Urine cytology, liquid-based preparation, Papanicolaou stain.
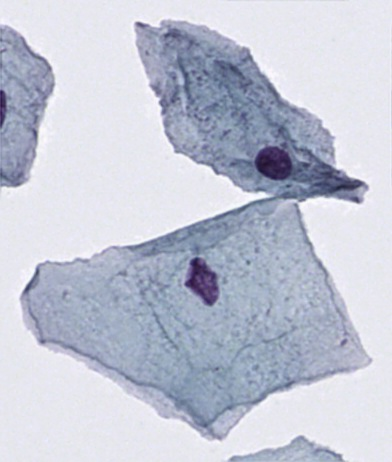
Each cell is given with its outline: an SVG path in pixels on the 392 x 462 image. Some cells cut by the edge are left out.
- d="M134 25L141 61L150 86L160 99L164 131L177 152L229 178L250 195L280 201L333 197L350 203L363 202L368 187L364 182L350 178L338 169L334 159V137L310 111L284 101L272 83L263 76L249 50L208 27L185 21L166 19L157 27L140 21Z": superficial squamous epithelial cell
- d="M372 363L350 320L344 299L311 245L299 206L285 199H264L248 203L240 209L196 221L162 237L136 245L104 249L89 259H75L63 263L44 261L36 267L34 277L20 297L24 324L42 346L82 361L92 371L102 374L145 401L158 415L190 423L209 441H224L233 426L256 403L271 393L318 383L340 373H352Z": superficial squamous epithelial cell
In this view: 2 superficial squamous cells.